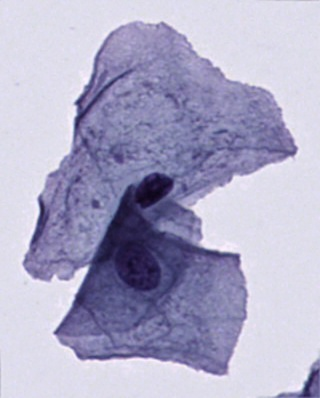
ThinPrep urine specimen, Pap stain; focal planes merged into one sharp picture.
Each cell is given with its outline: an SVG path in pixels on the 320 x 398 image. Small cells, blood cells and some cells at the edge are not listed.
- d="M271 93L261 87L226 78L208 59L196 55L188 39L168 23L134 21L106 37L94 59L90 82L76 102L77 117L74 121L72 150L48 175L39 195L40 215L24 258L27 272L41 281L52 277L69 279L89 263H126L149 252L169 261L180 262L184 257L182 247L195 245L202 235V225L192 210L193 204L229 183L236 175H248L262 166L285 161L295 155L297 147L285 126L281 109Z": superficial squamous cell
- d="M126 203L107 231L73 305L57 327V340L70 347L84 361L145 357L182 363L197 371L214 375H226L246 319L248 285L239 255L234 251H216L200 247L172 231L164 230L134 203Z": superficial squamous cell
Cells identified: 2 superficial squamous cells.